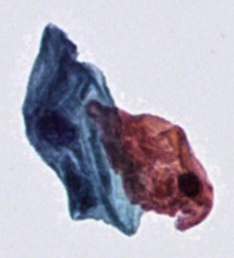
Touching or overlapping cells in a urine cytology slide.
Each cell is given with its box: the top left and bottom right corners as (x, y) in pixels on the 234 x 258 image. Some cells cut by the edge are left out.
Superficial squamous epithelial cell at (23, 25), (145, 235)
Superficial squamous epithelial cell at (87, 97), (215, 233)
In this view: 2 superficial squamous cells.